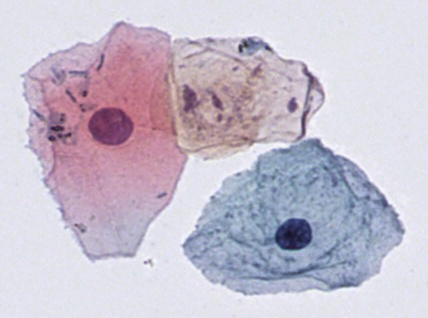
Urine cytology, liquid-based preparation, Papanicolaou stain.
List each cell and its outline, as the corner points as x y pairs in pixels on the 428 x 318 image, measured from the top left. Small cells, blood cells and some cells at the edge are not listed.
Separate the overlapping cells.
In this view: 3 superficial squamous cells.
1. Superficial squamous cell: [170 43 166 59 152 79 148 117 157 129 168 133 185 152 204 161 226 158 254 143 296 143 305 136 309 118 326 99 321 82 308 67 296 59 278 56 271 46 258 37 183 37]
2. Superficial squamous cell: [125 21 113 26 98 43 80 43 46 56 32 65 24 75 24 97 30 109 28 147 39 159 44 171 42 179 57 201 65 225 88 259 94 261 130 257 137 253 153 218 172 201 188 162 188 153 178 142 172 93 172 41 169 35 160 29 142 29]
3. Superficial squamous cell: [404 227 397 212 388 205 358 165 346 157 334 154 320 140 306 139 291 147 272 149 262 155 252 169 238 171 226 179 202 209 196 229 184 241 182 250 210 282 242 295 336 291 358 287 376 275 385 256 403 241]